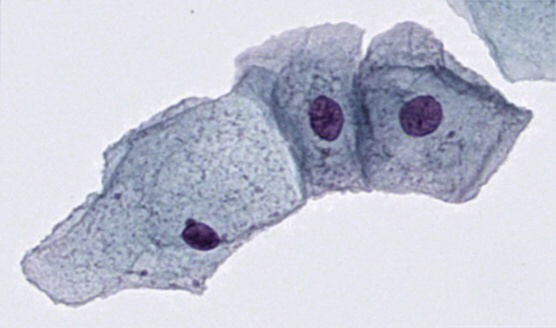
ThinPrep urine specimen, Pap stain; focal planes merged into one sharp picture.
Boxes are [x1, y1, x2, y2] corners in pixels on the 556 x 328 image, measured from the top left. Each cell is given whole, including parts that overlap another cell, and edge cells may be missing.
Superficial squamous cell at [232, 22, 376, 200]
Superficial squamous cell at [350, 22, 532, 204]
Superficial squamous cell at [20, 69, 316, 306]
In this view: 3 superficial squamous cells.